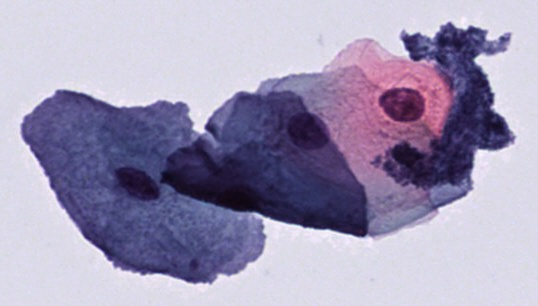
ThinPrep urine specimen, Pap stain; focal planes merged into one sharp picture.
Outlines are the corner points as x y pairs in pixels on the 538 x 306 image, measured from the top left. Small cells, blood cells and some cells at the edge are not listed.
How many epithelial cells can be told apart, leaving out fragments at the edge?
In this view: 3 superficial squamous cells.
Superficial squamous cell at [434 41 419 45 407 55 400 55 371 38 358 39 339 51 323 72 299 73 281 79 270 79 261 84 255 93 262 122 260 147 288 182 305 185 310 189 313 200 323 209 327 223 332 228 350 235 382 239 401 229 427 223 435 217 439 207 462 198 472 189 471 171 477 148 473 129 477 121 493 107 493 91 480 66 468 54 456 49 445 49]
Superficial squamous cell at [375 90 359 70 350 67 318 75 287 75 263 82 255 93 241 91 210 116 207 121 209 135 207 137 198 137 190 146 173 153 167 166 167 179 189 195 214 204 255 211 265 218 311 229 331 229 353 237 365 237 369 234 367 192 335 139 330 121 343 116 357 101 371 102]
Superficial squamous cell at [25 117 21 134 41 163 59 204 78 226 83 237 99 247 117 269 141 275 161 273 193 283 211 283 219 275 238 273 263 252 263 223 255 215 259 195 245 164 215 140 194 134 186 103 157 101 145 107 113 107 83 93 59 91]